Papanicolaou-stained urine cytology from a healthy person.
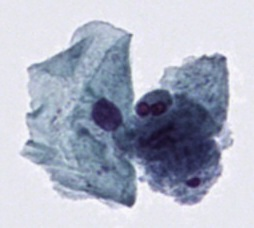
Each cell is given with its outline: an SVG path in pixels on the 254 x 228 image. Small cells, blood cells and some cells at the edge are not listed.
- d="M224 56H191L180 66L166 68L161 78V87L146 93L137 102L133 120L118 136L117 143L122 152L131 156L135 138L141 130L155 128L167 122L193 136H215L220 133L229 110V69Z": superficial squamous epithelial cell
- d="M89 22L74 32L71 45L67 50L45 62L31 64L27 69L31 106L25 121L31 136L22 147L21 155L43 167L57 194L65 199L95 198L111 206H133L137 200V177L129 156L139 121L135 112V88L129 59L131 35L127 30L105 22Z": superficial squamous epithelial cell
- d="M132 117L117 134L120 152L126 159L143 168L147 183L155 192L171 196L175 202L185 206H193L202 201L221 178L223 168L221 151L208 131L201 126L196 112L190 108H182L156 120Z": superficial squamous epithelial cell
Cells identified: 3 superficial squamous cells.